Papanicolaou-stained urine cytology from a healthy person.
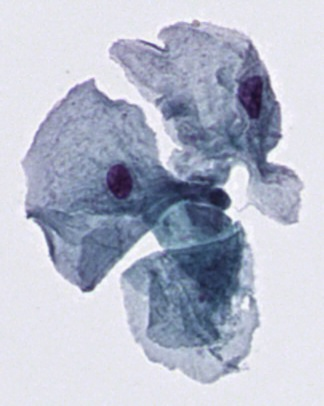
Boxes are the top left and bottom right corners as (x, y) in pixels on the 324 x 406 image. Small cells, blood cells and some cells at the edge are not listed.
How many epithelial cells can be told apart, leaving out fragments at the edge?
4 superficial squamous cells.
- (108, 21), (282, 169): superficial squamous cell
- (22, 80), (180, 293): superficial squamous cell
- (141, 137), (250, 298): superficial squamous cell
- (120, 227), (260, 383): superficial squamous cell